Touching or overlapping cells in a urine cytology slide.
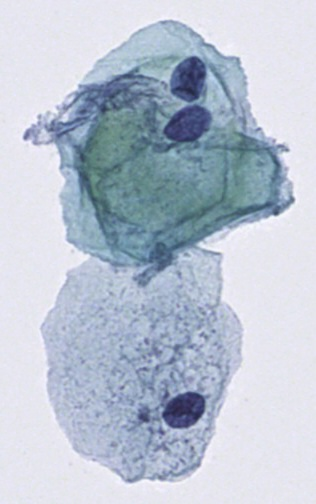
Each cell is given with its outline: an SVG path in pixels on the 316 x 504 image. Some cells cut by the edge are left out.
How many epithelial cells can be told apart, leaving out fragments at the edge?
In this view: 2 superficial squamous cells.
1. Superficial squamous cell: d="M174 20H162L141 28L97 63L81 87L66 98L62 104V116L48 125V136L60 148L62 156L60 170L64 176V187L60 192L66 237L70 243L86 253L116 266L149 264L163 268L178 254L210 236L224 234L243 224L276 216L294 204V188L288 170L280 159V152L260 131L252 116L248 102V83L241 62L235 56H225L217 52L195 31Z"
2. Superficial squamous cell: d="M215 250L182 246L170 240H154L140 254L116 252L108 258L94 256L71 269L55 305L42 324V336L48 356V395L59 426L80 456L107 466L124 481L179 482L187 479L200 466L204 452L216 434L218 415L228 386L242 363V324L232 308L222 300V256Z"